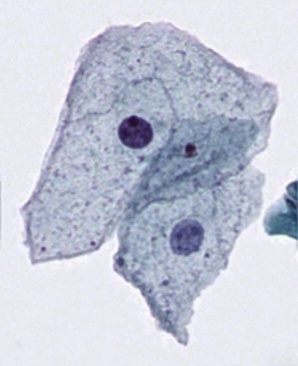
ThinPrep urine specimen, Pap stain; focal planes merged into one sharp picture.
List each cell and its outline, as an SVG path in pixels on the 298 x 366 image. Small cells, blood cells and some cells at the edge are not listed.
Superficial squamous cell at d="M276 87L272 82L235 67L200 44L193 35L170 23L153 21L138 27L113 25L90 40L78 57L73 80L59 115L53 141L45 156L39 181L31 199L22 207L25 245L32 261L44 263L54 259H70L95 251L147 204L216 185L249 167L250 162L267 146L271 119L279 102Z"
Superficial squamous cell at d="M227 119L188 121L170 134L153 155L141 180L131 189L125 213L117 229L119 249L113 257V268L140 291L158 326L182 345H187L189 340V321L193 316V305L198 294L224 271L239 235L255 223L263 211L265 176L249 164L251 154L243 139L241 125Z"
2 superficial squamous cells.